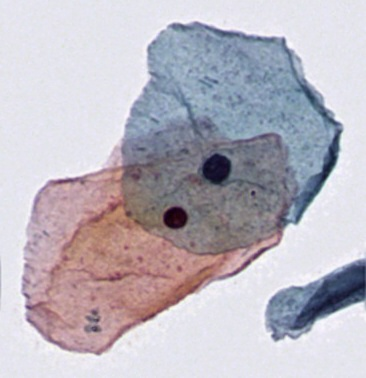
Urine cytology, liquid-based preparation, Papanicolaou stain.
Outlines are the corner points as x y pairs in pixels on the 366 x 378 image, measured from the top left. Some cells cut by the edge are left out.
1. Superficial squamous cell: [171 23 154 38 147 49 149 83 129 112 121 142 121 155 125 165 123 196 129 213 151 231 167 237 189 252 221 255 257 244 279 233 285 225 302 219 305 209 325 183 339 157 343 125 335 113 326 107 321 93 308 81 301 57 289 49 287 41 282 37 226 31 199 21]
2. Superficial squamous cell: [281 147 270 139 235 141 225 137 208 122 187 114 167 130 146 141 138 150 129 152 121 148 120 160 107 163 103 169 82 177 53 179 43 185 33 199 31 217 27 223 27 243 23 249 25 268 21 289 27 302 27 322 53 346 73 353 103 355 123 334 157 317 193 292 246 270 263 253 271 251 281 242 281 210 295 185]
2 superficial squamous cells.